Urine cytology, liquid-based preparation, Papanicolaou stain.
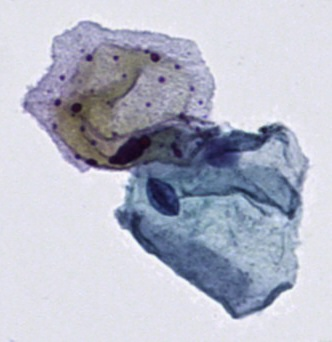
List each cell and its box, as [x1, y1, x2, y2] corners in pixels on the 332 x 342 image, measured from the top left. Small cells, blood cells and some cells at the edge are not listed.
Superficial squamous cells: [22, 21, 224, 171]; [114, 123, 308, 319]
In this view: 2 superficial squamous cells.